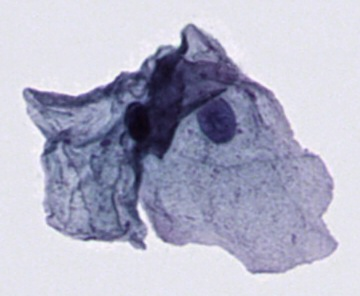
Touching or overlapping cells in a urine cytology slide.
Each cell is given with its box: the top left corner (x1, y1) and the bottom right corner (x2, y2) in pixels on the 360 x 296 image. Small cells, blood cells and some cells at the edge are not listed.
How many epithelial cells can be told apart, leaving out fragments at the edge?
2 superficial squamous cells.
Superficial squamous cell at x1=24, y1=46, x2=218, y2=250
Superficial squamous cell at x1=128, y1=24, x2=338, y2=274